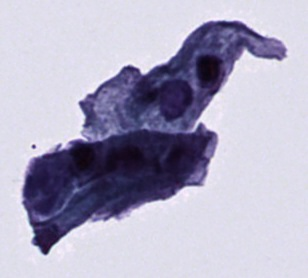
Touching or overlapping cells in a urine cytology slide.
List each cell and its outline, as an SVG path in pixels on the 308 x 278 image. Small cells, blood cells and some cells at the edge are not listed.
1. Superficial squamous epithelial cell: d="M284 43L256 34L238 21H210L189 36L176 57L164 65H158L136 83L124 109L123 121L126 131H150L160 135H173L191 130L213 96L227 82L233 66L248 49L259 57L284 59Z"
2. Superficial squamous epithelial cell: d="M218 135L207 127H200L184 135H163L146 129H134L102 141H72L66 146L64 153L76 190L60 210L35 226L33 245L38 251L48 253L63 236L86 221L122 219L144 203L174 197L184 187L205 184L210 161L218 146Z"
Cells identified: 2 superficial squamous cells.